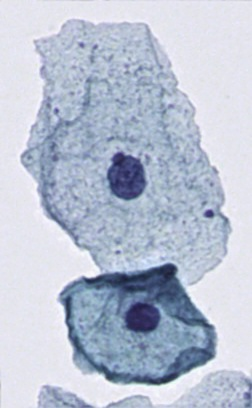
Papanicolaou-stained urine cytology from a healthy person.
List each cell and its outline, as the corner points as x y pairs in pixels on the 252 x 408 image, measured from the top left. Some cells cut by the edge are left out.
- [72 19 62 26 60 34 36 41 36 49 42 60 40 73 44 83 44 97 38 118 30 130 28 148 20 161 34 176 45 214 58 222 106 274 145 275 164 284 178 282 190 286 224 260 226 243 232 228 222 212 224 192 220 177 200 144 196 112 191 102 178 90 176 76 165 50 155 39 152 30 144 23 92 24 85 20]: superficial squamous epithelial cell
- [218 335 206 316 193 304 178 280 175 269 169 264 137 272 106 272 98 276 84 276 69 283 58 294 58 304 64 308 66 328 74 352 74 364 82 373 99 374 115 384 159 386 182 377 212 360 216 354]: superficial squamous epithelial cell
In this view: 2 superficial squamous cells.